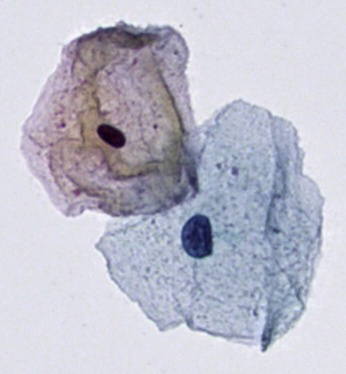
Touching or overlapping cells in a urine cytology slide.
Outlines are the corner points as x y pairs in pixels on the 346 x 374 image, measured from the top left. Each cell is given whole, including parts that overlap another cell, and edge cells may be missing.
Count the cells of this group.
In this view: 2 superficial squamous cells.
Superficial squamous epithelial cell at [173 27 135 27 119 23 82 35 64 47 57 68 47 79 34 111 23 125 21 151 30 172 43 183 52 203 63 214 75 217 92 209 118 217 149 215 169 209 187 197 195 187 201 157 201 136 197 131 185 73 189 50 185 39]
Superficial squamous epithelial cell at [234 101 220 108 201 128 185 133 163 159 118 182 111 202 112 217 97 243 97 249 103 253 113 283 133 299 161 330 171 331 185 325 193 331 251 345 265 351 294 328 307 307 315 269 323 248 323 197 317 183 303 173 303 152 297 131 290 122 264 107 245 101]